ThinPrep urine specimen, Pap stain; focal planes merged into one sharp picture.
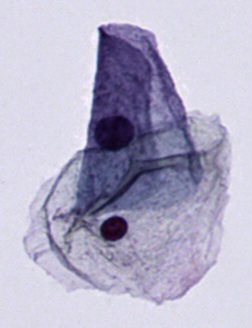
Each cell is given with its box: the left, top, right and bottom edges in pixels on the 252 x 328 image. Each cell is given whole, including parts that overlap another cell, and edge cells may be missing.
Superficial squamous cells: left=80, top=24, right=204, bottom=214; left=24, top=110, right=233, bottom=303
In this view: 2 superficial squamous cells.